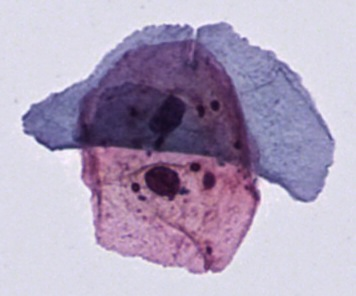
ThinPrep urine specimen, Pap stain; focal planes merged into one sharp picture.
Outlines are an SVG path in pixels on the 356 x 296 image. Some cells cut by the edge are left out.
- d="M21 117V126L29 140L49 152L107 148L153 155L194 153L205 157L231 159L247 165L305 206H315L314 202L325 192L337 151L336 140L326 128L325 120L312 100L311 91L297 69L277 53L249 41L235 27L225 23L203 26L149 23L128 33L95 69L74 86L59 92Z": superficial squamous epithelial cell
- d="M144 42L127 59L106 71L86 93L79 106L81 178L87 186L96 243L104 251L143 257L170 268L204 274L222 271L223 275L237 259L260 209L263 178L259 143L251 131L236 84L213 48L203 41L192 39Z": superficial squamous epithelial cell
2 superficial squamous cells.